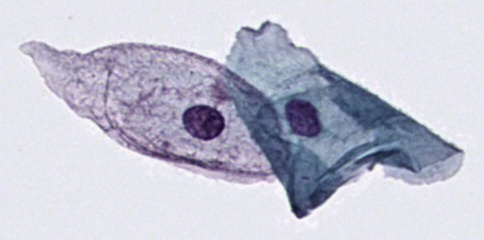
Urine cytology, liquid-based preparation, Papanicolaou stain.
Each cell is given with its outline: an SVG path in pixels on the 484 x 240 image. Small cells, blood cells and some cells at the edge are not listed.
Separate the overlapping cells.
In this view: 2 superficial squamous cells.
1. Superficial squamous cell: d="M21 46V50L37 66L46 86L78 115L92 120L124 148L201 176L235 184L286 181L296 169V148L287 136L281 116L273 103L246 78L238 76L208 56L170 46L135 42L104 46L85 54L57 50L40 42H25Z"
2. Superficial squamous cell: d="M238 30L233 48L222 69V82L252 140L258 144L285 189L288 204L296 217L306 218L338 189L358 181L366 172L382 168L394 180L413 186H424L450 179L464 162V150L460 146L450 144L367 89L326 68L309 49L293 43L280 24L266 22L258 28Z"